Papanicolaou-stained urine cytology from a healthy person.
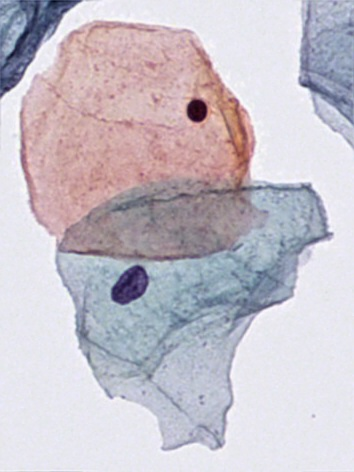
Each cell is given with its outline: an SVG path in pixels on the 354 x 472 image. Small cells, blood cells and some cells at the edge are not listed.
1. Superficial squamous epithelial cell: d="M71 30L58 45L54 62L34 78L19 112L21 168L27 185L30 210L37 222L49 234L59 238L62 250L87 256H108L118 260L174 262L185 258H205L240 247L251 234L257 221L247 193L251 182V163L255 154V132L250 114L217 76L196 33L185 28L113 20H95Z"
2. Superficial squamous epithelial cell: d="M309 184L249 182L241 186H209L183 178L161 179L135 186L111 198L70 225L60 235L55 265L74 301L75 334L79 348L107 396L144 405L157 416L161 444L165 449L174 450L196 442L212 450H219L224 443L227 412L233 404L231 365L237 345L261 310L281 304L293 296L299 267L312 246L333 237L323 200Z"
Cells identified: 2 superficial squamous cells.